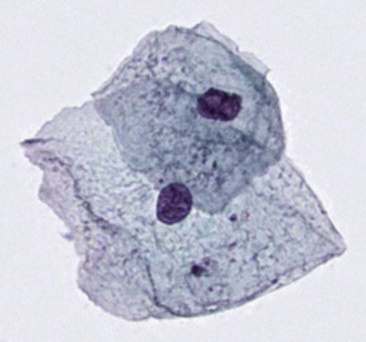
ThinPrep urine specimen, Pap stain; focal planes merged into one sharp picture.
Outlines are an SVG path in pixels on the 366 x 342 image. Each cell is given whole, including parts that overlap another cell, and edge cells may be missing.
1. Superficial squamous epithelial cell: d="M169 25L161 31L148 33L139 42L133 55L119 65L110 80L96 93L93 105L113 134L125 163L155 187L165 204L171 207H193L215 215L224 210L233 197L238 196L267 167L283 157L285 129L281 119V107L275 89L267 80V67L263 61L251 53L239 50L232 40L207 21L187 29L179 25Z"
2. Superficial squamous epithelial cell: d="M21 143V149L28 160L43 172L39 199L58 215L66 235L81 256L77 284L101 309L121 319L142 321L148 317L176 319L213 315L285 287L345 252V241L325 213L321 201L281 148L259 141L225 117L213 113L191 89L171 79L146 71H136L120 83L101 89L88 104L59 111L42 126L35 137Z"
Cells identified: 2 superficial squamous cells.